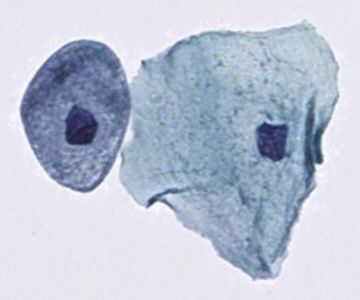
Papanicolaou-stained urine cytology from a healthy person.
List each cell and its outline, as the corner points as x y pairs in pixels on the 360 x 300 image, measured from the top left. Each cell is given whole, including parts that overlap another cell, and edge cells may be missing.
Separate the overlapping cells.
In this view: 2 superficial squamous cells.
1. Superficial squamous epithelial cell: [74 40 53 53 40 66 26 88 20 114 30 148 49 177 64 188 77 192 92 192 110 174 118 158 130 120 128 80 118 56 107 45 94 40]
2. Superficial squamous epithelial cell: [309 22 264 32 214 30 190 36 155 57 144 60 130 85 132 136 120 160 120 178 124 188 141 206 162 204 171 208 186 228 208 238 223 259 257 280 272 280 280 272 288 251 292 228 298 220 302 204 316 188 316 168 324 159 322 136 338 100 338 62 328 42]